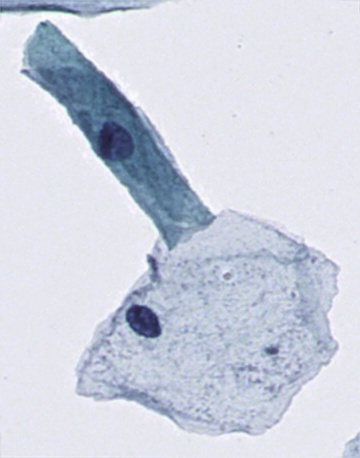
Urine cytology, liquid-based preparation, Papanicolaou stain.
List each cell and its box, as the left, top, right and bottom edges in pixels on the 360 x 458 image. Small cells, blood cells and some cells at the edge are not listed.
- left=22, top=21, right=214, bottom=247: superficial squamous epithelial cell
- left=76, top=209, right=338, bottom=435: superficial squamous epithelial cell
Cells identified: 2 superficial squamous cells.